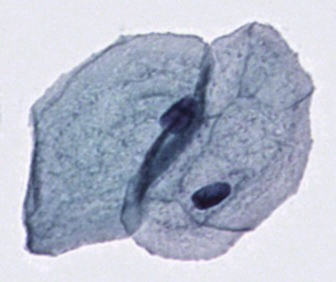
Papanicolaou-stained urine cytology from a healthy person.
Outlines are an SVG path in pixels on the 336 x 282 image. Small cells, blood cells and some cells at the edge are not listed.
1. Superficial squamous epithelial cell: d="M205 40L197 35L176 33L122 35L110 47L62 75L32 105L28 115L32 131V161L22 208L27 252L34 255H62L82 245L117 241L137 232L146 219L151 189L176 163L206 123V95L214 75V59Z"
2. Superficial squamous epithelial cell: d="M265 23H248L212 41L202 83L195 94L175 104L167 113L162 134L128 184L120 206V222L135 243L154 256L180 261H209L218 258L234 247L242 235L254 231L300 187L312 149L310 103L314 83L282 35Z"
2 superficial squamous cells.